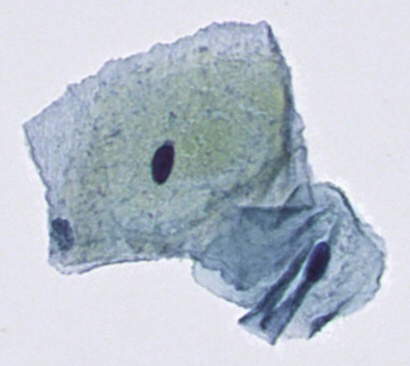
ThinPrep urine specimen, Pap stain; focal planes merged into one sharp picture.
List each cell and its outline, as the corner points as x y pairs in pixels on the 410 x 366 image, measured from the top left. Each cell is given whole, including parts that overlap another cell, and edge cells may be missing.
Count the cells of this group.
2 superficial squamous cells.
Superficial squamous cell at [268 22 215 23 191 37 173 43 153 45 147 53 111 60 97 74 68 86 61 98 26 123 23 131 29 155 45 183 49 208 49 261 57 271 71 275 123 261 193 259 220 270 256 301 297 271 309 243 307 224 315 210 313 173 303 140 303 119 295 108 291 71]
Superficial squamous cell at [335 184 309 183 300 187 279 207 243 207 227 212 223 217 220 233 193 263 192 275 201 285 216 295 250 307 251 311 239 325 270 345 283 339 310 339 337 317 355 313 379 293 387 263 387 245 376 230 358 218 347 195]